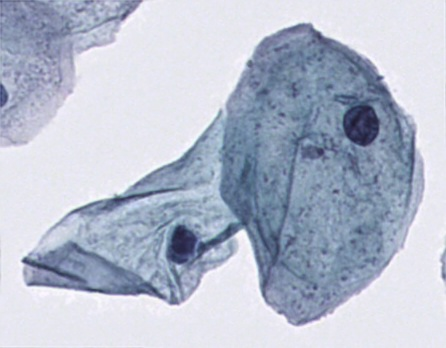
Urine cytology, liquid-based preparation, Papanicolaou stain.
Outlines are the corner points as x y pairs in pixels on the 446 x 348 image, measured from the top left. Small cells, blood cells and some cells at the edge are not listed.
1. Superficial squamous epithelial cell: [307 22 283 28 263 38 247 62 237 88 225 105 225 133 218 183 223 201 247 228 259 272 259 289 263 300 295 326 304 326 332 313 335 308 367 288 380 275 406 241 410 224 425 192 425 165 417 149 415 120 396 103 371 60 346 45 321 35]
2. Superficial squamous epithelial cell: [252 121 224 112 182 157 147 175 125 194 85 204 65 214 46 232 37 248 25 259 23 279 26 284 69 288 110 296 147 294 169 304 185 302 209 271 225 263 238 251 238 232 249 222 257 208 261 177 261 141]
2 superficial squamous cells.